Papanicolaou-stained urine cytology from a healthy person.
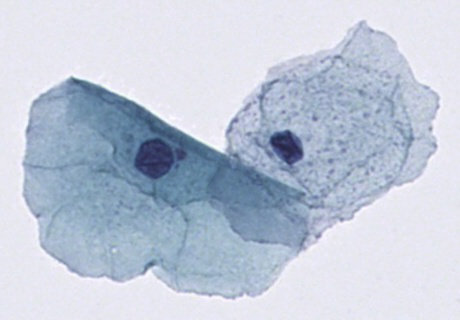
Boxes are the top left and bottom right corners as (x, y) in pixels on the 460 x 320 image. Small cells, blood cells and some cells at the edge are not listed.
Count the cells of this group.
2 superficial squamous cells.
1. Superficial squamous epithelial cell: (206, 22), (440, 251)
2. Superficial squamous epithelial cell: (24, 78), (312, 298)